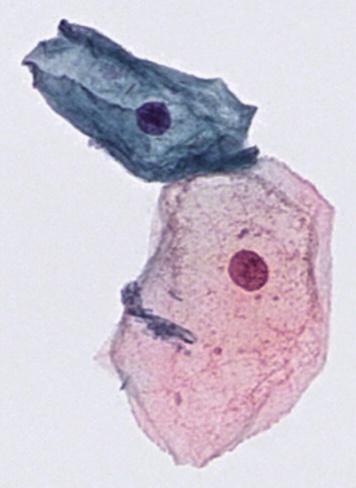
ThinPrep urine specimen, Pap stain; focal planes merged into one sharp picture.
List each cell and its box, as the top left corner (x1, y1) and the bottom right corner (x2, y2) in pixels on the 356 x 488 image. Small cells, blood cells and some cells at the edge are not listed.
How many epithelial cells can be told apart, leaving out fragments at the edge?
2 superficial squamous cells.
Superficial squamous cells: x1=23, y1=20, x2=260, y2=184; x1=106, y1=146, x2=334, y2=468